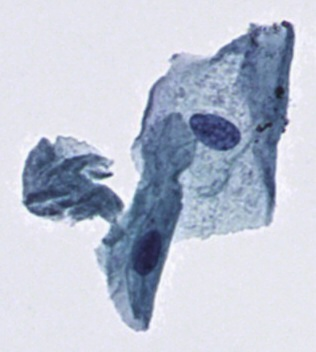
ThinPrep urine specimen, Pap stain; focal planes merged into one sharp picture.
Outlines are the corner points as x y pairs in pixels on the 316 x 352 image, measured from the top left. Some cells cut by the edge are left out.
- [290 21 282 20 270 26 250 26 244 35 217 51 212 58 201 58 183 52 172 56 170 70 152 86 142 128 132 146 132 158 141 172 142 183 156 198 156 214 170 234 177 239 232 234 240 230 266 227 272 221 276 206 278 140 288 122 286 112 290 92 290 66 296 35 294 24]: superficial squamous cell
- [180 116 169 116 142 128 132 148 132 157 142 173 134 202 126 214 112 224 110 232 96 248 96 260 108 281 110 300 125 323 137 332 148 330 152 320 160 277 184 208 182 176 194 163 200 147 195 132]: superficial squamous cell
2 superficial squamous cells.